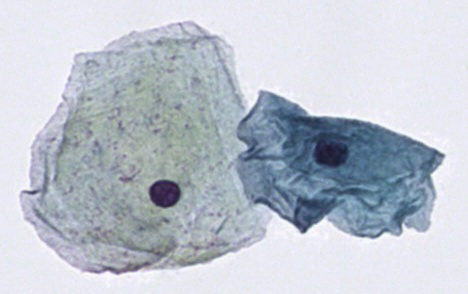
Urine cytology, liquid-based preparation, Papanicolaou stain.
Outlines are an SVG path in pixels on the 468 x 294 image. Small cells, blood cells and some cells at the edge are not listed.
Superficial squamous cell at d="M192 21H180L147 31L130 32L98 53H78L72 64L62 102L35 139L28 173L29 187L20 194L22 211L41 240L60 257L82 271L128 273L148 269H180L208 263L222 254L244 249L258 243L266 235L274 189V158L255 142L254 125L236 77V59L232 48L222 37L212 35Z"
Superficial squamous cell at d="M258 94L252 111L241 122L239 129L246 144V151L238 161V173L247 194L254 201L272 209L278 217L298 231H306L322 219H328L342 232L367 239H375L381 235L399 237L407 231H424L429 227L430 213L436 200L432 173L443 163L442 153L376 123L346 117H313L299 105L268 91Z"
Cells identified: 2 superficial squamous cells.